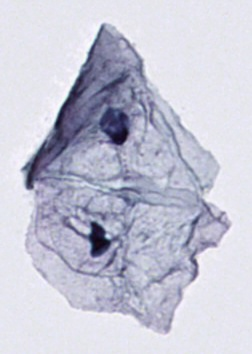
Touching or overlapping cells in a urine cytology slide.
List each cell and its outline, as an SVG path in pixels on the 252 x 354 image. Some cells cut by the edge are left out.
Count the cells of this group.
2 superficial squamous cells.
Superficial squamous cell at d="M105 23L99 29L69 98L62 105L56 125L20 173L25 187L34 191L42 185L81 183L98 189L122 191L134 199L153 205H186L202 201V196L209 192L218 177V161L198 143L155 86L146 79L143 59L114 25Z"
Superficial squamous cell at d="M32 189L34 213L24 245L42 277L54 285L72 307L82 311L130 315L156 333H170L175 311L184 298V291L200 273L198 255L219 244L230 227L229 217L190 191L160 189L145 181H132L120 187H99L75 177H48Z"